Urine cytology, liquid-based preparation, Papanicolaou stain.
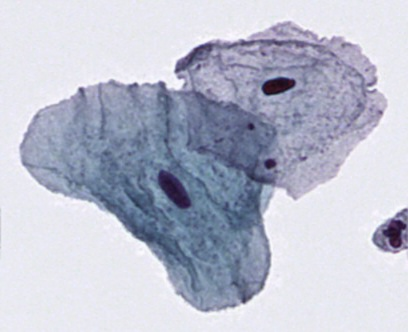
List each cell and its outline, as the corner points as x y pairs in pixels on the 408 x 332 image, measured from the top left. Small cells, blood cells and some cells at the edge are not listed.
1. Superficial squamous epithelial cell: [194 48 178 61 174 68 175 76 186 86 178 93 178 113 190 150 216 164 242 171 262 184 280 186 296 200 331 179 355 146 374 130 386 111 385 98 374 89 378 78 376 68 356 44 339 36 319 38 287 20 242 40 214 40]
2. Superficial squamous epithelial cell: [32 118 20 146 20 158 33 178 58 194 88 200 98 204 102 210 113 213 128 231 148 244 165 265 170 284 187 303 201 312 219 312 250 301 261 293 270 270 270 246 264 230 264 213 275 190 282 185 284 179 278 150 278 134 268 120 236 103 206 96 194 88 170 90 164 82 124 84 115 80 84 86 69 99 42 108]
In this view: 2 superficial squamous cells.